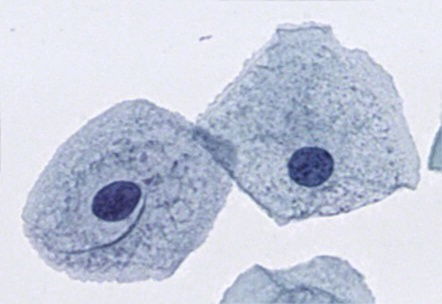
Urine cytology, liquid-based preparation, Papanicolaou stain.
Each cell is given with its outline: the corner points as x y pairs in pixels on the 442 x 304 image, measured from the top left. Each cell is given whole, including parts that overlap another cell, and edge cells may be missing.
Superficial squamous cell at [317 22 280 25 269 42 247 61 241 74 198 117 195 126 202 147 217 165 231 176 240 190 249 194 279 224 292 224 309 218 326 218 351 212 383 200 397 190 414 190 419 186 419 154 409 134 400 96 391 76 367 52 345 49 338 43 332 29]
Superficial squamous cell at [236 148 221 138 208 134 177 112 159 108 148 100 139 98 117 103 86 123 58 148 27 196 23 207 24 234 37 254 49 266 65 272 75 280 165 280 211 232 215 219 233 188 233 172 237 166]
Cells identified: 2 superficial squamous cells.